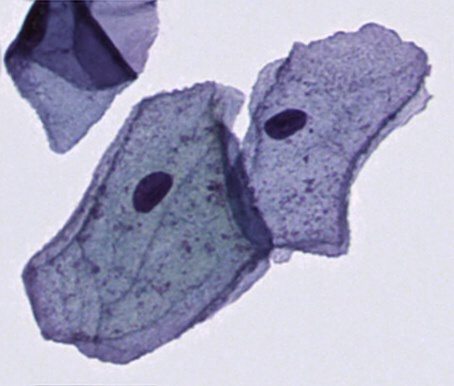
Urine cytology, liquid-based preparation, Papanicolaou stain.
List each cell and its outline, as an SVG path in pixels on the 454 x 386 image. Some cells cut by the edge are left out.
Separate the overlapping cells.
Cells identified: 3 superficial squamous cells.
- d="M153 2L37 1L32 5L21 23L20 31L8 47L3 63L17 90L38 113L49 145L57 154L62 155L70 150L103 117L119 91L129 87L139 77L147 50L159 29L157 8Z": superficial squamous cell
- d="M421 47L404 42L386 27L368 23L352 33L340 31L312 43H295L287 58L265 65L255 81L249 100V131L230 164L228 178L231 213L241 230L258 248L269 255L301 251L324 257H341L348 252L351 241L349 197L353 181L377 145L390 132L425 108L429 102L425 80L431 72V65Z": superficial squamous cell
- d="M244 92L236 87L213 81H201L185 89L161 91L141 100L133 107L115 141L103 153L83 199L67 223L41 251L29 259L21 277L27 297L31 301L39 329L47 341L71 343L88 357L105 363L126 365L173 341L189 328L214 315L244 294L268 270L273 238L253 197L241 156V147L233 132L237 115L245 103Z": superficial squamous cell